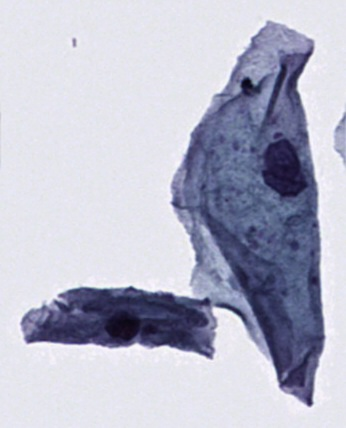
ThinPrep urine specimen, Pap stain; focal planes merged into one sharp picture.
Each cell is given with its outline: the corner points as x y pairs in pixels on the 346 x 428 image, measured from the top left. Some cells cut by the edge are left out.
- [269 22 240 55 228 86 221 94 212 98 209 109 191 134 189 149 171 181 171 202 180 222 189 233 195 250 195 268 191 273 192 293 216 308 230 310 238 315 253 342 273 362 279 376 280 388 311 406 317 365 325 345 325 318 319 270 319 191 315 182 307 122 297 82 315 46 306 36 293 32 283 24]: superficial squamous cell
- [21 324 23 338 29 342 96 344 108 348 125 348 139 342 147 348 171 346 186 352 195 352 211 360 215 357 217 320 211 304 203 299 187 298 169 292 147 292 137 288 74 288 63 292 47 306 27 312]: superficial squamous cell
2 superficial squamous cells.